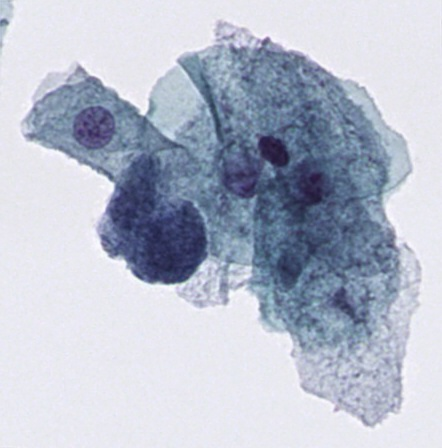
Touching or overlapping cells in a urine cytology slide.
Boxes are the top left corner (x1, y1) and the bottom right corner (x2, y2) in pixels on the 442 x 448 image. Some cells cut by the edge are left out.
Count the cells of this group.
In this view: 4 superficial squamous cells.
Superficial squamous cells: x1=158, y1=20, x2=395, y2=279; x1=19, y1=66, x2=200, y2=196; x1=140, y1=47, x2=409, y2=271; x1=246, y1=153, x2=421, y2=428